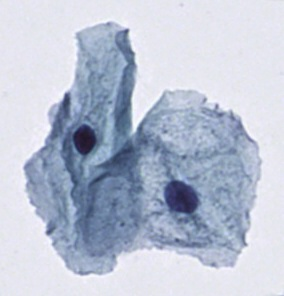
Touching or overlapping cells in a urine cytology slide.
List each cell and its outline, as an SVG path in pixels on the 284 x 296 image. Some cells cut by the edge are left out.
1. Superficial squamous cell: d="M114 22L90 26L77 34L78 56L74 82L62 100L48 110V120L52 125L50 134L41 149L24 165L28 200L43 220L56 252L71 271L78 274H107L112 271L117 256L134 247L144 212V190L138 168L140 144L132 135V95L138 77V66L128 30Z"
2. Superficial squamous cell: d="M170 90L164 93L156 106L147 113L132 138L113 155L93 167L76 186L74 232L78 248L87 258H114L118 254L142 248H158L188 254L212 268H230L236 264L240 252L246 246L250 211L255 204L256 187L260 178L258 145L247 134L234 112L210 103L196 90Z"
Cells identified: 2 superficial squamous cells.